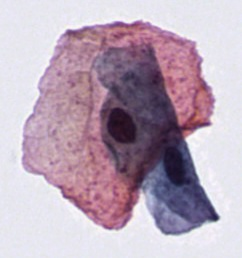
Urine cytology, liquid-based preparation, Papanicolaou stain.
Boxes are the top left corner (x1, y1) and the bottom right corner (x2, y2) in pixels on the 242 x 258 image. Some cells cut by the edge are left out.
Superficial squamous cells: x1=22, y1=20, x2=214, y2=233; x1=99, y1=49, x2=219, y2=235
Cells identified: 2 superficial squamous cells.